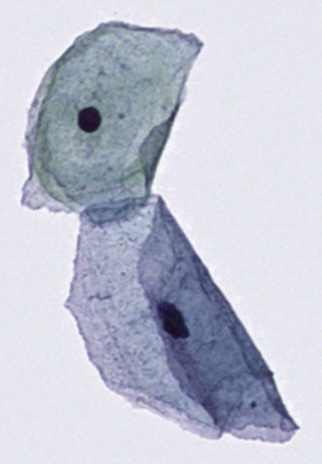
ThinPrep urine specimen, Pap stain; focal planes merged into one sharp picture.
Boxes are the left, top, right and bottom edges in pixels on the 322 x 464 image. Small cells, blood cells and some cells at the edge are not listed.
Superficial squamous epithelial cell at left=22, top=23, right=205, bottom=225
Superficial squamous epithelial cell at left=65, top=196, right=299, bottom=444
Cells identified: 2 superficial squamous cells.